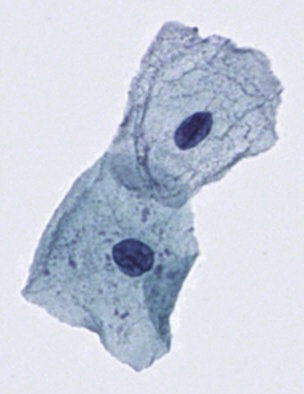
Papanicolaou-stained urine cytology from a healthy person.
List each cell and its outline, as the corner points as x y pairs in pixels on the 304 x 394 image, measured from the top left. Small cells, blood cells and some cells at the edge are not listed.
- [168 21 158 31 140 63 140 73 130 83 125 115 104 157 104 163 122 186 133 193 150 197 164 206 176 209 184 207 200 188 222 179 239 160 254 157 274 146 278 141 276 116 283 88 272 71 269 59 260 50 238 47 222 35 202 37 190 25]: superficial squamous cell
- [112 149 74 181 72 189 54 211 40 237 22 296 26 301 44 308 68 325 90 329 100 337 102 344 112 355 135 370 144 371 170 351 170 315 184 279 200 255 200 247 194 231 194 214 188 203 189 195 183 186 124 149]: superficial squamous cell
In this view: 2 superficial squamous cells.